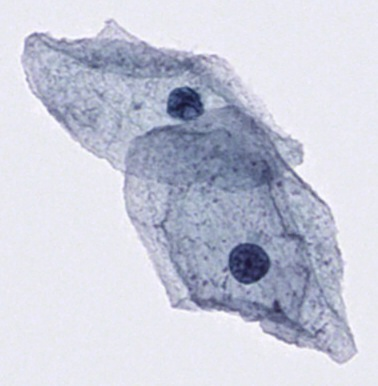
Urine cytology, liquid-based preparation, Papanicolaou stain.
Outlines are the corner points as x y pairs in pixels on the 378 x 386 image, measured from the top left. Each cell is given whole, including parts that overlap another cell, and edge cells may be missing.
1. Superficial squamous cell: [25 41 23 71 33 94 43 101 47 110 81 147 97 157 103 157 127 175 174 187 205 183 225 191 248 191 273 181 286 168 296 166 303 157 299 144 273 127 261 100 220 57 151 47 129 35 113 21 92 38 55 39 47 33 31 33]
2. Superficial squamous cell: [138 138 129 150 125 166 125 209 173 307 183 311 203 309 233 313 248 321 257 322 265 332 290 345 317 349 341 365 352 360 357 354 357 343 347 323 341 295 343 259 337 247 337 226 328 204 284 163 277 151 272 132 245 112 227 109 206 113 191 121 163 125]
2 superficial squamous cells.